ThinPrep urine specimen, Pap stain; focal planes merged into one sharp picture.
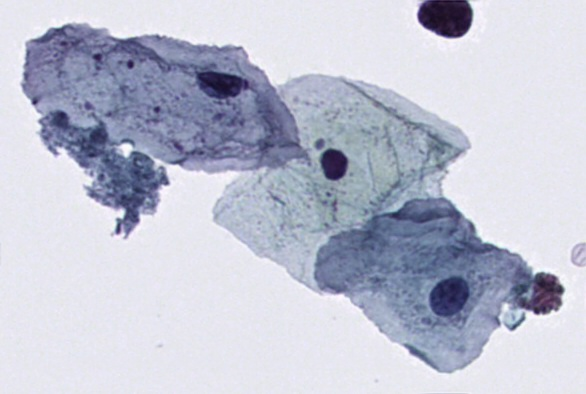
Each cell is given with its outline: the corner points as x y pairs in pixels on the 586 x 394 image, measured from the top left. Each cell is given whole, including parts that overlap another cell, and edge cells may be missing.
- [25 49 25 67 21 81 24 92 43 119 57 122 70 137 107 145 129 143 157 160 180 165 190 171 206 173 252 171 262 167 274 169 290 162 299 153 299 130 293 114 263 71 250 63 246 50 241 46 196 45 159 35 116 39 107 29 89 27 84 23 71 23 49 29 41 38 28 42]: superficial squamous epithelial cell
- [303 75 287 81 273 92 264 104 263 117 267 129 259 149 257 164 253 169 241 172 229 181 213 209 213 220 243 241 255 254 283 265 297 281 319 293 336 295 352 288 393 247 426 245 456 213 455 207 441 193 445 172 450 164 467 153 471 145 461 130 388 89 345 77]: superficial squamous epithelial cell
- [330 238 321 247 315 260 316 290 327 295 345 293 389 339 401 343 407 351 441 373 453 373 478 357 499 324 504 304 519 302 528 291 533 277 532 269 523 257 480 240 470 220 465 219 442 197 417 199 396 211 381 213 364 227 344 231]: superficial squamous epithelial cell
Cells identified: 3 superficial squamous cells.